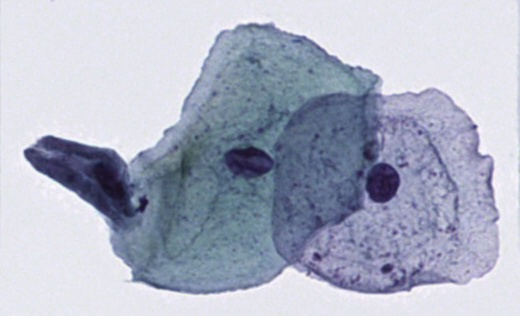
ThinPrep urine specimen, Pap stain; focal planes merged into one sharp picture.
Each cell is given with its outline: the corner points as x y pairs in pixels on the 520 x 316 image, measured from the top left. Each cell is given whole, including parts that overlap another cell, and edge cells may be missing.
1. Superficial squamous cell: [380 77 364 68 341 62 306 36 283 32 270 22 249 22 224 31 215 40 203 64 200 78 183 104 179 122 164 132 161 141 154 148 134 157 128 166 132 218 126 224 113 229 110 242 114 252 132 268 136 281 161 290 187 294 215 294 262 286 274 279 304 254 322 226 336 224 354 212 363 202 365 172 378 152 378 112 382 101]
2. Superficial squamous cell: [26 146 23 154 32 169 85 200 105 218 114 231 123 232 139 219 136 174 128 158 116 148 93 146 58 134 45 135]
3. Superficial squamous cell: [442 90 429 88 416 94 406 92 385 96 380 92 364 96 328 96 306 104 293 116 278 140 272 236 281 255 300 272 342 290 364 294 397 294 430 284 468 284 492 270 500 252 500 215 492 189 494 160 479 151 478 129 469 115]
In this view: 3 superficial squamous cells.